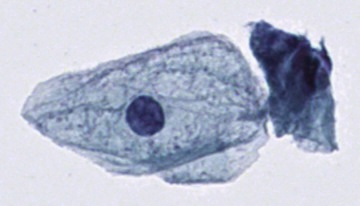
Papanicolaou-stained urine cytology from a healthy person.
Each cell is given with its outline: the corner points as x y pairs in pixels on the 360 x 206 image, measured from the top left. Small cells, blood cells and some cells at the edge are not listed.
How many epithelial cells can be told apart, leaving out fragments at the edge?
Cells identified: 2 superficial squamous cells.
1. Superficial squamous cell: [255 22 250 28 250 49 262 67 272 92 270 121 274 137 288 135 303 151 332 154 337 145 334 97 330 87 330 55 312 47 300 35 286 33 264 21]
2. Superficial squamous cell: [268 96 264 85 252 73 241 50 228 37 209 31 192 31 160 47 100 63 92 69 68 71 40 83 25 102 22 115 42 135 60 147 79 152 110 173 130 177 160 175 165 179 187 167 198 165 202 168 202 173 198 180 191 182 220 185 234 180 256 161 259 148 267 141]